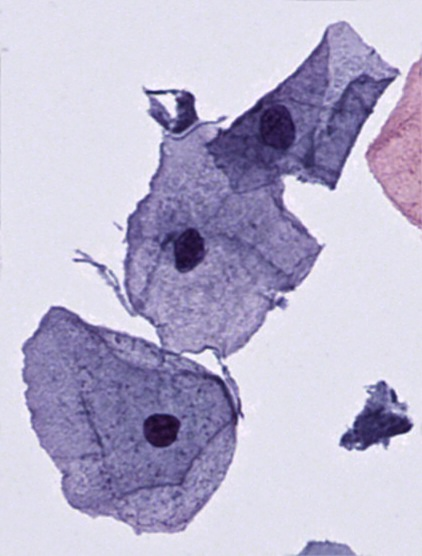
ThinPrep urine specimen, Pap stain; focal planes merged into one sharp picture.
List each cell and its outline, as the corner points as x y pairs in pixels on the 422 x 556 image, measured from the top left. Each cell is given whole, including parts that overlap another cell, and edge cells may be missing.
Superficial squamous epithelial cell at [398 70 365 43 351 25 343 20 333 22 328 26 321 44 273 92 260 97 229 129 220 131 211 140 211 157 230 188 239 194 252 194 274 185 283 176 333 188 340 178 365 120 387 86 398 79]
Superficial squamous epithelial cell at [203 122 183 136 165 137 159 147 159 164 149 182 151 192 140 200 127 220 127 251 123 260 123 302 131 314 140 316 152 325 165 350 175 354 197 354 209 350 219 358 226 358 244 347 261 328 269 310 276 304 277 293 297 288 307 278 321 252 321 246 299 218 284 206 283 184 276 151 253 130 238 126 225 130 214 122]
Superficial squamous epithelial cell at [51 308 36 332 24 344 23 378 27 386 25 401 31 413 31 425 55 466 63 472 61 491 74 509 89 516 108 516 130 525 137 534 176 534 184 531 211 500 231 465 237 446 237 388 231 380 225 380 205 370 189 358 161 350 143 338 137 338 129 332 90 324 66 308]
3 superficial squamous cells.